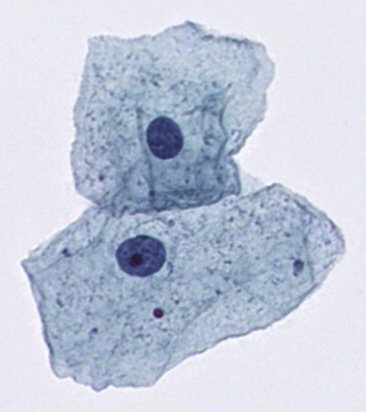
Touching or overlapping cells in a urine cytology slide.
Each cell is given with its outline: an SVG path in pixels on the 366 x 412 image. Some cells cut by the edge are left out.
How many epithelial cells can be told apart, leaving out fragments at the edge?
Cells identified: 2 superficial squamous cells.
- d="M261 43L238 36L211 34L195 22H183L161 34L131 40H121L115 36L91 38L79 96L73 108L75 138L71 147V169L75 190L95 205L115 214L197 208L213 204L235 190L241 171L233 160L263 120L267 110L266 90L275 76L273 62Z": superficial squamous epithelial cell
- d="M345 237L336 223L307 199L281 184L261 185L244 174L233 159L224 157L217 165L215 179L208 183L176 187L128 184L119 188L109 199L91 204L79 219L29 254L21 266L31 284L33 298L43 322V338L48 346L53 374L101 392L110 386H152L185 357L204 352L221 340L269 328L285 318L316 291L346 252Z": superficial squamous epithelial cell